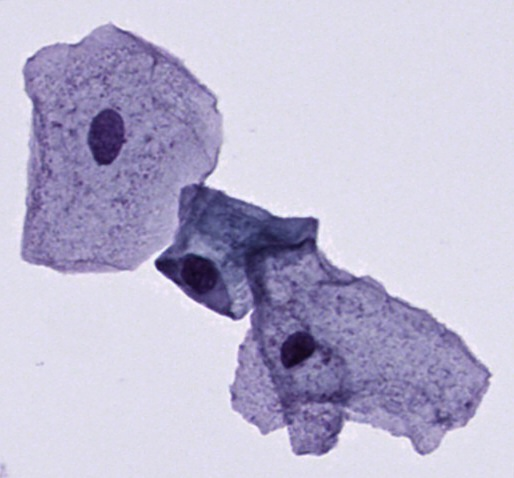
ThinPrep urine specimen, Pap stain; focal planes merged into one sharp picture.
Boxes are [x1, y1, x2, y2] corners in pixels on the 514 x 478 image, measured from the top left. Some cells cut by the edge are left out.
Superficial squamous cells: [21, 23, 223, 275]; [155, 183, 319, 321]; [231, 218, 492, 455]
In this view: 3 superficial squamous cells.